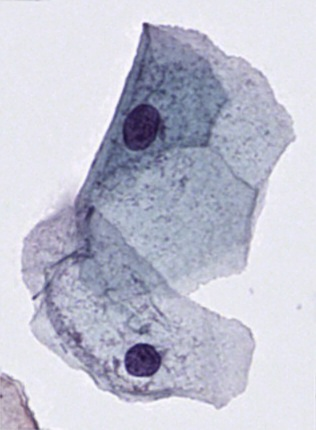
Papanicolaou-stained urine cytology from a healthy person.
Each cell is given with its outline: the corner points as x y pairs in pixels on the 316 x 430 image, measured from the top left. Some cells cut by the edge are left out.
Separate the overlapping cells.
2 superficial squamous cells.
1. Superficial squamous epithelial cell: [193 29 153 23 145 25 134 65 128 73 112 124 74 204 74 217 80 241 70 259 70 265 88 291 113 307 138 309 162 293 190 295 204 282 224 275 242 273 248 262 256 221 264 205 268 177 279 156 294 139 294 128 289 113 274 99 266 78 244 59 226 56 206 35]
2. Superficial squamous epithelial cell: [32 226 23 246 22 274 25 296 33 309 32 335 44 349 109 393 129 402 142 403 154 398 184 394 209 402 226 403 240 391 246 391 255 355 253 331 232 314 175 283 142 256 127 235 103 212 84 200 75 200 46 213]